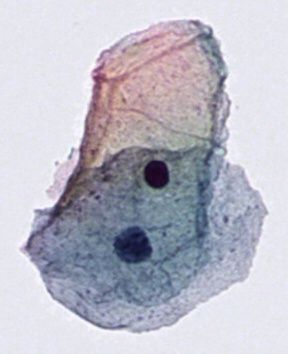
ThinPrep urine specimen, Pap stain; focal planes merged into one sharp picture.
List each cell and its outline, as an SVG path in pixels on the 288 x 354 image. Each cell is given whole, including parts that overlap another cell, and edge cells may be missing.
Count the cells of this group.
2 superficial squamous cells.
- d="M200 21H163L144 31L130 33L101 52L92 69V97L78 148V164L64 183L56 207L75 218L100 247L107 268L116 277L129 283H142L178 268L187 249L203 234L204 204L226 163L224 147L228 139L226 119L230 113V101L224 88L228 67L222 59L220 45L212 29Z": superficial squamous cell
- d="M268 209L258 193L250 187L243 169L234 163H224L210 147L130 149L113 155L96 169L78 171L64 197L53 208L40 209L35 213L32 235L22 251L40 271L53 298L90 324L113 331L147 333L174 325L180 317L208 298L222 293L247 277Z": superficial squamous cell